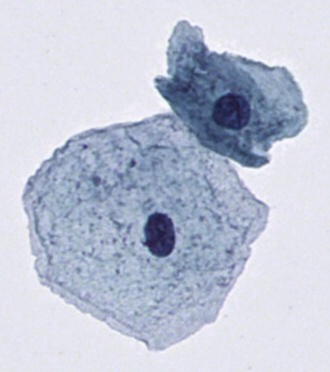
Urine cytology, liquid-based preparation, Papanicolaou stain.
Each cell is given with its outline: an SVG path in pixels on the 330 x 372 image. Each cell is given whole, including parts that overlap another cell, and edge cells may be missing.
Superficial squamous cell at d="M178 23L167 45V72L155 78L156 88L187 128L209 150L232 158L243 166H267L271 160V144L296 136L305 128L309 111L303 100V92L286 68L261 64L233 54H216L205 46L201 29L189 22Z"
Superficial squamous cell at d="M173 112L155 114L139 122L114 124L81 132L57 148L50 159L30 177L23 189V206L29 218V240L35 256V273L42 284L77 310L107 322L113 330L136 338L153 350H165L215 320L225 298L245 268L251 255L252 242L263 232L269 218L267 204L248 191L234 163L214 146L209 130L193 126Z"
In this view: 2 superficial squamous cells.